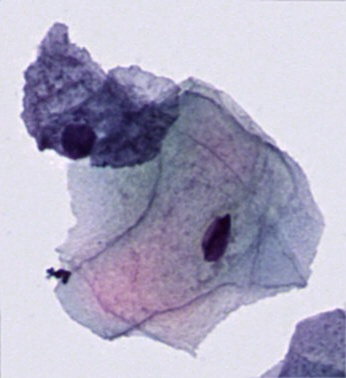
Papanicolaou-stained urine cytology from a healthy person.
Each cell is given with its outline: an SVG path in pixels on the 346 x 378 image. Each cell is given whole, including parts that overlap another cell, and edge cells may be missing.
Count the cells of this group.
2 superficial squamous cells.
- d="M54 24L39 43L37 56L23 75L25 87L21 121L39 149L59 153L71 161H87L96 167L126 169L155 160L177 116L179 91L170 79L151 75L140 67H118L104 73L86 50L72 44L65 23Z": superficial squamous epithelial cell
- d="M189 77L181 83L173 96L139 110L112 128L100 139L88 161L74 163L69 167L67 185L75 223L67 233V239L57 248L61 265L55 272V295L69 316L105 339L142 335L179 350L195 353L212 329L243 304L254 303L307 285L311 263L325 228V221L311 197L303 169L294 159L283 153L275 141L261 131L227 94L209 83Z": superficial squamous epithelial cell